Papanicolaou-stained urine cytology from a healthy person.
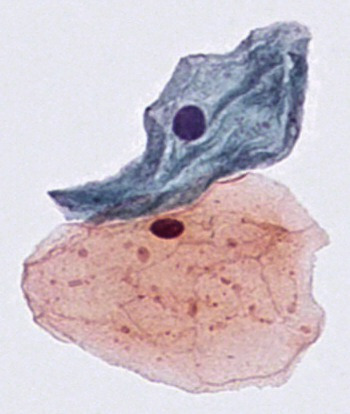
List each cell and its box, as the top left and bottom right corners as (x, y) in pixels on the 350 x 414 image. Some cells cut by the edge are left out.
- (49, 21), (311, 221): superficial squamous cell
- (21, 171), (329, 395): superficial squamous cell
2 superficial squamous cells.